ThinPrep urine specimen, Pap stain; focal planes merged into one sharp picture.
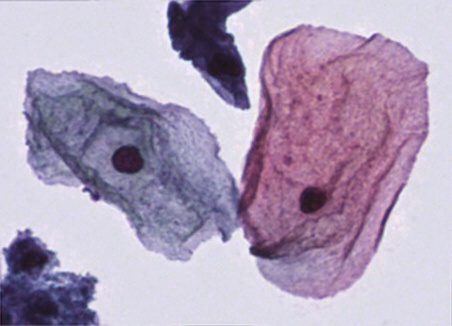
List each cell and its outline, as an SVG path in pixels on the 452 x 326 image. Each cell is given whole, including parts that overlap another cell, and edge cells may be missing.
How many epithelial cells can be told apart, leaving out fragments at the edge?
3 superficial squamous cells.
- d="M171 3L168 9V32L174 51L191 62L204 81L225 102L236 109H248L250 99L246 90V68L233 37L226 29L227 10L221 3L213 1Z": superficial squamous epithelial cell
- d="M303 23L270 41L262 57L260 106L250 146L242 162L236 208L242 232L248 239L250 253L258 264V271L284 292L309 299H327L358 281L382 240L386 222L410 177L418 149L430 128V100L426 85L430 69L403 44L392 41L381 33L360 37L354 33Z": superficial squamous epithelial cell
- d="M29 75L24 95V115L28 121V163L42 183L81 187L92 199H103L125 213L136 237L144 247L172 261L192 259L197 248L212 239H232L248 204V193L236 185L222 159L216 135L201 118L181 105H164L142 97L112 77H92L73 71L52 73L44 69L34 70Z": superficial squamous epithelial cell